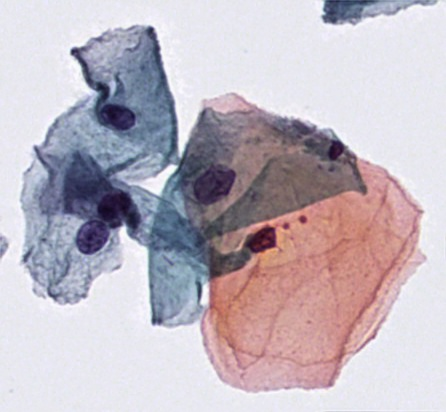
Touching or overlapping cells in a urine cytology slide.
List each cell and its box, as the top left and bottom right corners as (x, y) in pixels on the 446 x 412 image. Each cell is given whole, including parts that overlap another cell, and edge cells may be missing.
Superficial squamous cells: (71, 24), (177, 154); (39, 25), (182, 196); (154, 94), (361, 276); (21, 142), (131, 304); (63, 174), (257, 282)
In this view: 5 superficial squamous cells.